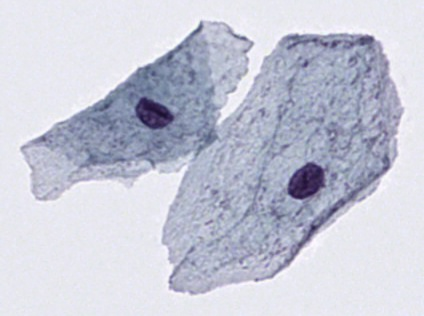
Touching or overlapping cells in a urine cytology slide.
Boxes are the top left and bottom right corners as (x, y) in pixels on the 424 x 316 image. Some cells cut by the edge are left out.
Superficial squamous cells: (20, 22), (252, 202); (162, 34), (402, 294)
2 superficial squamous cells.